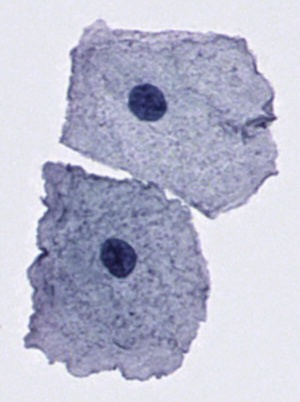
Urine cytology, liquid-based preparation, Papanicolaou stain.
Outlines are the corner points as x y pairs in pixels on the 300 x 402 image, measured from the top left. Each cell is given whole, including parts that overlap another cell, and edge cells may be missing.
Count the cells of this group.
Cells identified: 2 superficial squamous cells.
Superficial squamous cell at [86 27 70 55 72 71 66 93 64 127 60 134 60 143 106 167 128 172 144 183 158 185 178 195 206 217 218 217 241 206 258 191 268 177 278 172 278 149 270 134 270 127 276 119 272 109 274 89 257 70 253 53 244 38 193 31 114 31 102 21 95 21]
Superficial squamous cell at [44 163 42 177 46 213 41 216 36 232 40 254 30 263 26 273 34 291 34 311 24 344 28 348 39 349 53 363 66 366 75 377 116 371 131 381 147 381 176 372 182 367 184 358 192 347 198 327 208 317 210 273 190 209 182 201 167 198 162 188 153 183 92 175 82 167 58 161]